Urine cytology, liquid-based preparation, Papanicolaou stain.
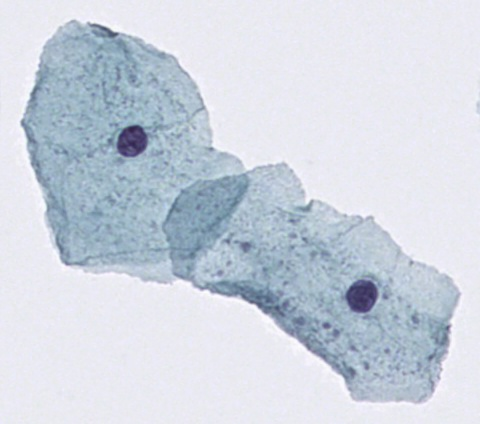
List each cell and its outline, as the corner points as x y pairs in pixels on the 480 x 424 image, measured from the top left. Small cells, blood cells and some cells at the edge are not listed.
1. Superficial squamous epithelial cell: [73 20 59 29 44 46 33 92 22 118 22 130 26 134 30 162 46 200 46 226 52 234 58 254 69 266 95 274 122 272 158 284 170 284 178 278 190 278 200 258 227 230 236 208 246 194 248 178 243 164 236 157 224 154 213 146 210 118 198 86 175 57 130 34 119 34 100 24 84 24]
2. Superficial squamous epithelial cell: [181 193 166 220 166 235 170 242 174 269 178 275 188 279 198 290 241 298 260 308 281 329 301 341 309 351 338 372 356 401 422 404 432 398 450 348 450 320 460 298 460 290 447 276 427 264 410 260 370 216 340 214 329 204 307 199 300 180 284 162 260 166 242 176 194 184]
Cells identified: 2 superficial squamous cells.